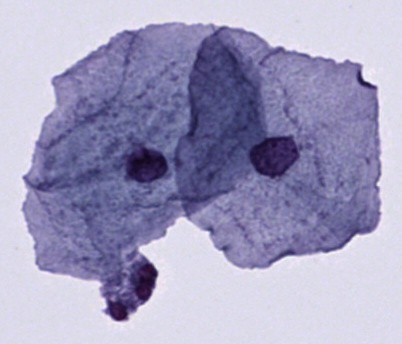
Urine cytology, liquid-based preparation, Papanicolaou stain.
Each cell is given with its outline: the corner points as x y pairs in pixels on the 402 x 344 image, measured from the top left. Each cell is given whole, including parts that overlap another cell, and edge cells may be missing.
Superficial squamous cell at [215 28 200 44 191 68 191 126 173 156 173 168 187 218 195 226 205 230 214 246 222 251 230 263 246 270 264 270 285 256 306 256 339 250 357 234 375 230 381 217 381 201 377 190 381 175 377 87 364 80 361 68 356 62 337 62 323 56 267 46 260 37 244 30]
Superficial squamous cell at [224 29 211 24 191 26 170 22 153 24 139 30 122 31 53 80 57 106 43 121 33 152 33 163 25 175 29 192 23 204 23 216 35 238 35 260 39 268 45 272 70 274 83 280 100 280 112 265 132 253 137 246 157 240 179 217 192 217 219 196 231 192 250 175 255 167 257 148 267 134 261 84 253 66 235 50]
In this view: 2 superficial squamous cells.